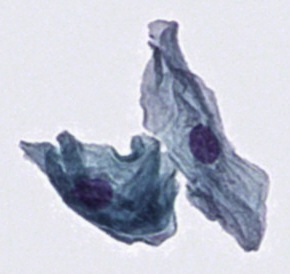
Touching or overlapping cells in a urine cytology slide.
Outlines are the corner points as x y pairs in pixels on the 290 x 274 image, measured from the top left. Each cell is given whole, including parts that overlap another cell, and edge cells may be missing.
1. Superficial squamous cell: [154 21 149 24 151 57 147 61 139 88 143 127 168 147 173 161 185 177 185 195 193 207 223 227 240 246 253 253 259 249 267 227 269 177 261 167 243 159 229 143 221 124 214 93 199 76 186 67 177 45 177 23]
2. Superficial squamous cell: [19 143 23 155 47 175 59 195 75 213 90 220 117 241 159 247 172 238 177 230 175 201 181 187 179 168 153 135 135 135 128 152 125 153 111 145 82 143 68 131 61 132 57 137 61 150 51 143]
Cells identified: 2 superficial squamous cells.